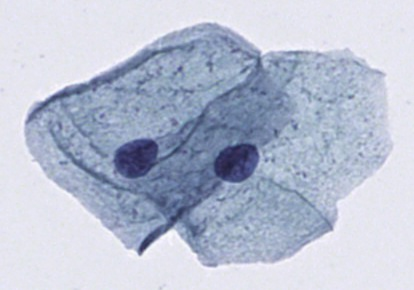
Papanicolaou-stained urine cytology from a healthy person.
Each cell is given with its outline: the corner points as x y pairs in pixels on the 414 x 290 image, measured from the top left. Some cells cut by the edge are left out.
1. Superficial squamous cell: [217 23 200 23 163 35 109 71 86 83 71 85 43 101 37 101 27 114 27 147 46 176 75 195 103 225 114 232 122 244 136 253 149 249 179 219 215 193 222 182 237 181 251 175 259 163 261 149 276 138 291 115 291 103 279 82 267 69 261 53 248 40]
2. Superficial squamous cell: [380 71 367 65 349 49 324 53 271 51 261 57 243 82 215 97 200 116 190 123 181 139 154 166 149 176 149 189 157 205 170 217 182 239 194 250 203 265 218 267 227 263 283 261 332 229 337 221 338 200 375 173 385 163 393 147 387 127 385 77]
In this view: 2 superficial squamous cells.